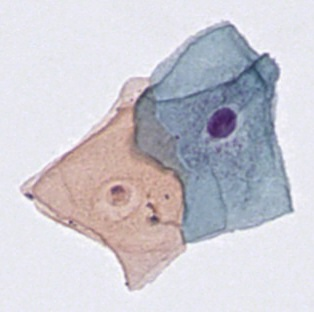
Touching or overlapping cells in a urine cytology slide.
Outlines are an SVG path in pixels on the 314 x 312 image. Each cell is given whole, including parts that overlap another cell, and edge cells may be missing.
- d="M227 20L211 24L189 37L158 65L149 77L145 90L137 96L133 111L134 150L147 162L173 172L183 186L181 226L189 242H202L226 232L248 230L269 220L287 216L294 209L283 152L275 132V88L279 79V67L271 56L257 54L243 34Z": superficial squamous epithelial cell
- d="M149 78H129L112 110L74 148L22 186L24 194L31 197L34 208L46 219L77 231L88 240L102 245L120 264L123 280L130 292H136L145 284L152 283L171 262L187 253L182 223L188 173L179 159L174 137L155 115Z": superficial squamous epithelial cell
2 superficial squamous cells.